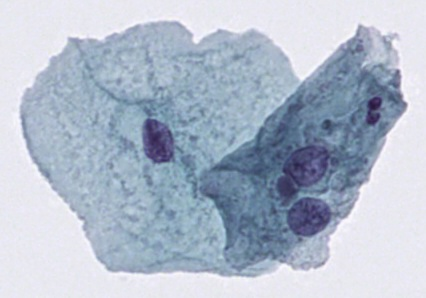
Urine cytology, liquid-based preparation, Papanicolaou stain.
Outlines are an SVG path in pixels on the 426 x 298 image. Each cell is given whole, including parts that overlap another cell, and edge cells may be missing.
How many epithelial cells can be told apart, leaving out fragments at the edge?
In this view: 2 superficial squamous cells.
1. Superficial squamous epithelial cell: d="M71 39L22 97L21 125L32 160L54 190L77 213L83 223L86 237L103 266L115 273L191 271L258 277L280 266L285 260L289 244L284 220L285 206L295 190L292 171L303 146L299 123L300 85L287 55L263 33L254 29L239 35L219 30L197 43L188 29L176 21H155L134 26L102 40Z"
2. Superficial squamous epithelial cell: d="M375 28L361 26L354 36L307 77L285 105L266 118L251 142L229 154L203 176L199 186L219 210L227 231V247L233 256L256 257L271 265L286 263L297 271H310L326 263L330 238L355 207L359 189L367 183L374 163L384 148L387 133L407 109V102L401 91L397 53L390 42Z"